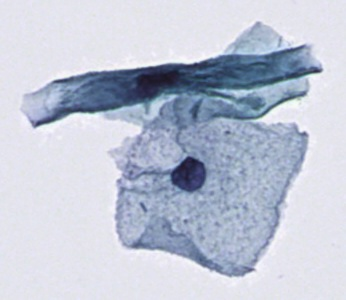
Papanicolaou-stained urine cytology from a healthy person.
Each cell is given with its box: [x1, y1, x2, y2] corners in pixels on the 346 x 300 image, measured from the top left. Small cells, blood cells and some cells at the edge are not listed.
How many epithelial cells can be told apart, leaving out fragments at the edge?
In this view: 2 superficial squamous cells.
Superficial squamous cells: [22, 23, 324, 132]; [107, 93, 307, 277]